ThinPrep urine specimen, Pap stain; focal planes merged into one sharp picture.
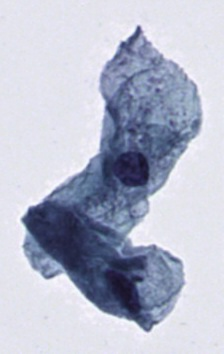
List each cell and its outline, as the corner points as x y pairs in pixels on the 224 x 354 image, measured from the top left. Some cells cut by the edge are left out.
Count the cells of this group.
In this view: 3 superficial squamous cells.
Superficial squamous epithelial cell at [136 27 119 46 100 75 100 92 106 100 100 146 112 177 125 187 152 195 164 184 189 142 201 131 202 103 197 87 174 61 163 58 150 45 144 29]
Superficial squamous epithelial cell at [134 157 100 155 94 158 81 173 66 180 46 201 30 207 23 215 22 223 29 238 63 271 70 273 87 259 105 259 118 255 125 247 129 232 146 217 150 207 148 192 142 183 140 164]
Superficial squamous epithelial cell at [31 209 34 225 28 228 29 237 68 273 78 289 97 308 114 317 132 319 145 331 152 331 169 316 186 281 184 265 179 257 156 245 127 245 90 222 46 203]